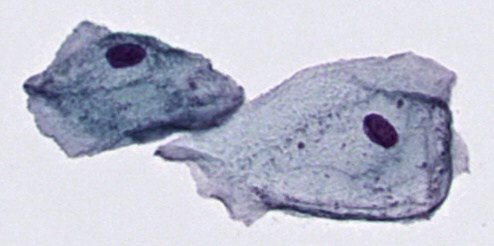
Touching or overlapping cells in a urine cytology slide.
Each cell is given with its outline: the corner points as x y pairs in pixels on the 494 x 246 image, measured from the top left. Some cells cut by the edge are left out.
1. Superficial squamous cell: [23 86 29 95 27 109 34 117 37 129 53 139 61 151 72 159 121 149 133 143 159 143 178 133 189 135 213 129 228 122 245 102 245 91 241 85 220 73 202 55 177 49 151 35 115 33 89 21 78 24 49 68 29 77]
2. Superficial squamous cell: [469 167 469 151 453 127 449 106 457 78 435 61 413 53 347 59 303 69 237 109 219 111 194 124 185 131 184 138 165 143 156 152 162 161 185 165 190 171 200 196 221 202 230 218 246 225 257 222 267 211 282 211 296 217 320 217 336 221 425 221 443 205 454 177]
In this view: 2 superficial squamous cells.